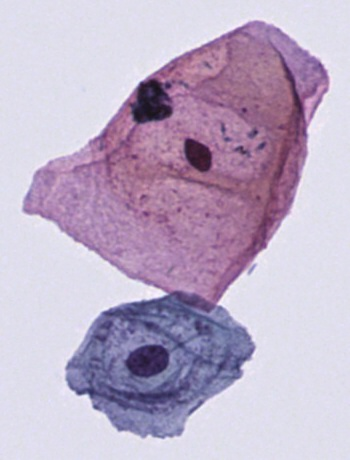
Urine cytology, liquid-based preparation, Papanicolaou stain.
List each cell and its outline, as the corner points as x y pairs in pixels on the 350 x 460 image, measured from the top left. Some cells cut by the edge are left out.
Superficial squamous cell at [329 75 317 58 297 46 289 36 274 26 259 20 243 24 208 44 183 53 144 79 103 131 84 148 70 156 55 158 34 173 22 202 22 210 25 214 53 222 65 234 126 276 169 296 175 296 190 306 209 308 219 302 235 278 250 268 290 212 307 160 307 124 318 102 327 93 330 85]
Superficial squamous cell at [247 330 225 308 187 292 175 292 162 298 121 304 105 311 91 324 87 336 65 368 65 378 74 393 88 396 92 405 121 432 148 438 174 438 183 432 190 413 242 377 243 366 255 350 255 342]
In this view: 2 superficial squamous cells.